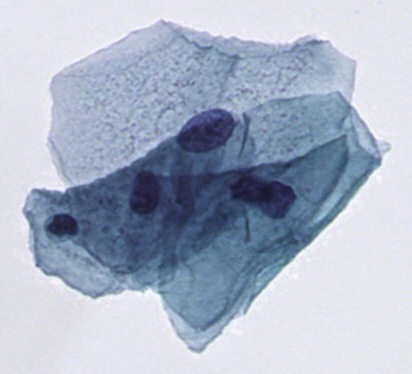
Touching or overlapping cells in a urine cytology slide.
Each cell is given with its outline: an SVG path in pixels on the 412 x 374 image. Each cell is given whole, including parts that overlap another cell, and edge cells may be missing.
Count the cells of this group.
Cells identified: 3 superficial squamous cells.
1. Superficial squamous cell: d="M353 57L317 39L268 43L230 41L177 26L151 23L134 37L90 54L50 78L43 89L47 107L50 154L69 195L75 219L92 252L103 265L121 279L136 282L170 265L201 242L234 229L262 212L299 175L343 140V118L357 79V65Z"
2. Superficial squamous cell: d="M335 93L324 91L297 97L273 98L248 105L193 126L173 150L168 184L170 209L164 290L167 309L175 331L194 354L200 355L212 347L244 307L277 278L302 246L338 215L359 187L372 177L379 157V145L366 125Z"
3. Superficial squamous cell: d="M250 135L229 109H218L201 114L166 142L119 165L90 184L74 188L28 190L21 203L30 260L40 271L94 301L125 294L155 299L170 297L174 292L175 281L184 258L215 227L236 213L248 198L256 174V156Z"